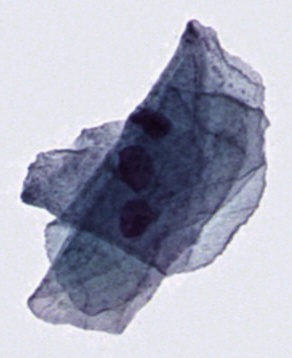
ThinPrep urine specimen, Pap stain; focal planes merged into one sharp picture.
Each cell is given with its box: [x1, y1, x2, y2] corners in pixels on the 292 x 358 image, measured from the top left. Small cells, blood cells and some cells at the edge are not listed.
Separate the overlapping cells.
3 superficial squamous cells.
Superficial squamous cells: [47, 22, 267, 315]; [22, 91, 270, 276]; [29, 88, 249, 338]